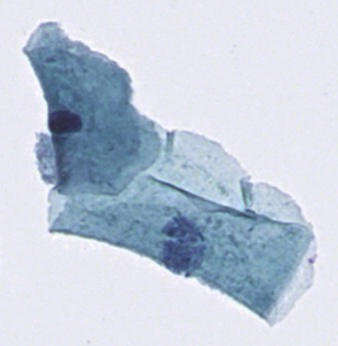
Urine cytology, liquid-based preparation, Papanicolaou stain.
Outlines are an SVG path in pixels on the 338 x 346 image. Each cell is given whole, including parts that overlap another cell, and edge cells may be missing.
- d="M47 21L33 31L23 47V52L43 87L47 101L49 132L35 141L39 173L47 185L61 187L74 195H115L124 190L139 173L150 168L161 151L163 131L157 123L146 118L131 105L133 88L131 77L125 69L102 53L70 40L59 24Z": superficial squamous cell
- d="M49 189L47 228L52 234L96 239L149 257L169 271L193 277L207 287L233 297L270 325H277L313 285L317 255L315 235L297 203L272 185L252 183L243 167L220 144L197 133L181 129L166 133L161 131L158 134L147 133L125 152L81 157L63 179Z": superficial squamous cell
Cells identified: 2 superficial squamous cells.